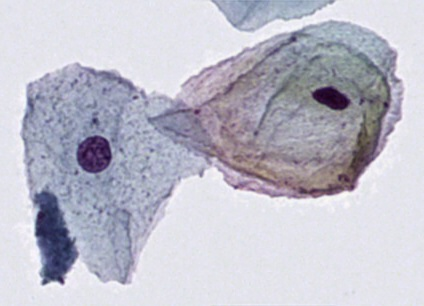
Papanicolaou-stained urine cytology from a healthy person.
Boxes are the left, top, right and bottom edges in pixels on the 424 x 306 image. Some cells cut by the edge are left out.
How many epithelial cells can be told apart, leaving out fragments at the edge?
In this view: 3 superficial squamous cells.
- left=154, top=21, right=404, bottom=199: superficial squamous cell
- left=22, top=63, right=214, bottom=285: superficial squamous cell
- left=31, top=191, right=78, bottom=283: superficial squamous cell